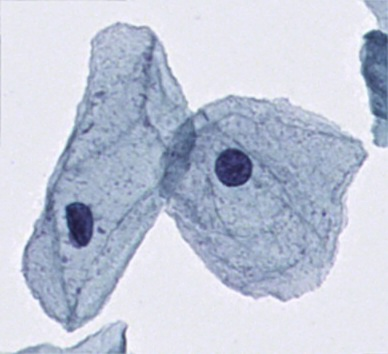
ThinPrep urine specimen, Pap stain; focal planes merged into one sharp picture.
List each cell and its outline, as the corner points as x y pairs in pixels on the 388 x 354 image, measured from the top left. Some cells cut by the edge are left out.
Superficial squamous epithelial cell at [141 25 116 23 94 35 86 93 76 111 72 134 48 183 44 211 34 225 22 257 22 274 27 287 39 300 42 309 68 331 80 329 104 309 131 257 164 209 166 199 186 175 194 154 196 129 188 103 169 69 161 41 152 29]
Superficial squamous epithelial cell at [223 97 189 114 170 136 160 159 156 184 163 207 176 221 181 235 206 267 227 287 255 299 270 295 282 301 291 301 320 286 334 265 338 253 338 237 348 223 346 194 368 157 366 148 361 141 345 133 333 122 317 113 300 109 283 97 272 100 237 95]
Cells identified: 2 superficial squamous cells.